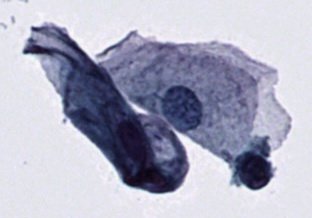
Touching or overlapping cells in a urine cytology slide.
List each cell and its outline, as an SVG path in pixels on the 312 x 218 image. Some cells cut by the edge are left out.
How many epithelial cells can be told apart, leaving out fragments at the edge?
In this view: 2 superficial squamous cells and 1 urothelial cell.
- d="M98 57L96 67L121 98L142 112L165 121L188 140L210 149L213 154L230 163L250 151L262 155L270 154L284 143L291 131L292 119L279 104L274 93L278 71L270 65L250 59L234 45L218 41L161 43L133 31Z": superficial squamous cell
- d="M35 27L24 44V53L39 59L46 77L62 95L65 116L100 147L127 185L150 193H172L178 190L188 174V158L184 146L170 125L157 115L134 111L118 93L110 75L100 65H96L62 28L53 23H42Z": superficial squamous cell
- d="M254 147L232 161V182L234 185L260 191L272 180L274 167L268 159V153Z": urothelial cell